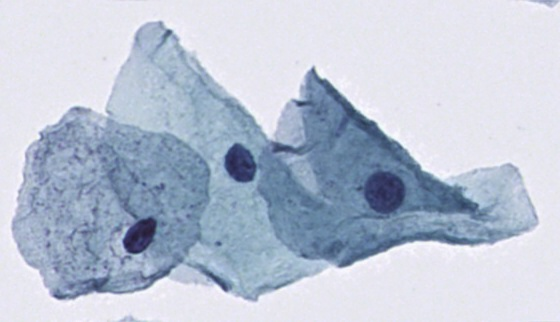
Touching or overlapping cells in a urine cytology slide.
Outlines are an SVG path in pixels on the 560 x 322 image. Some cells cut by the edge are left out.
1. Superficial squamous epithelial cell: d="M141 26L134 37L128 60L122 65L110 93L106 116L98 134V154L104 177L112 193L133 221L152 233V244L166 260L171 278L182 283L216 285L230 295L256 301L265 293L321 272L330 262L338 241L326 203L302 179L296 169L295 150L266 137L251 114L205 72L197 58L182 47L173 32L162 22L152 21Z"
2. Superficial squamous epithelial cell: d="M258 161V187L266 199L272 229L280 241L302 256L314 257L335 267H350L362 259L398 245L419 241L467 247L488 245L531 231L538 222L522 177L514 165L472 170L442 183L424 171L392 137H388L370 119L359 114L316 69L308 71L302 81L300 95L284 107L276 135L266 145Z"
3. Superficial squamous epithelial cell: d="M73 107L62 121L44 129L40 133V139L27 149L24 184L20 189L18 209L12 221L14 239L25 261L41 273L48 291L62 301H70L89 293H132L146 289L158 279L168 276L186 257L198 239L200 218L208 205V163L176 135L144 131L111 121L91 109Z"
Cells identified: 3 superficial squamous cells.